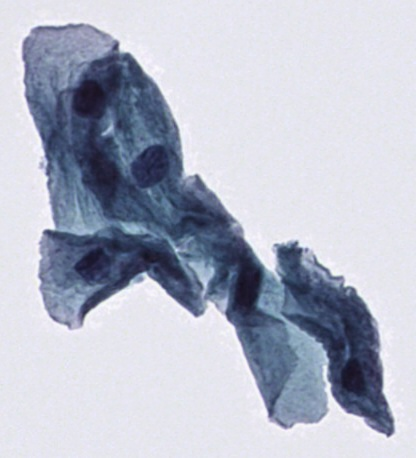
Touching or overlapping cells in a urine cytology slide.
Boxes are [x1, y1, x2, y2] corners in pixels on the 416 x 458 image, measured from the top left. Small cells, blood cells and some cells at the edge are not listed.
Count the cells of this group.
In this view: 6 superficial squamous cells.
Superficial squamous cells: [22, 23, 151, 235]; [76, 51, 224, 247]; [113, 212, 212, 317]; [38, 227, 148, 329]; [274, 241, 394, 435]; [222, 253, 329, 429]